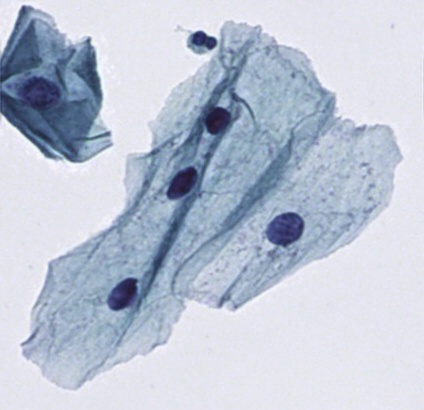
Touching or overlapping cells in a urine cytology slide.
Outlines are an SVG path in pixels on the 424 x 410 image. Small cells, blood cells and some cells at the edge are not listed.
1. Superficial squamous cell: d="M24 5L0 58L2 113L48 158L66 159L75 163L86 161L104 152L112 144L110 129L100 120L102 85L93 43L88 37L71 43L61 33L50 14Z"
2. Superficial squamous cell: d="M256 25L238 28L226 18L222 19L221 41L212 59L181 88L165 97L160 113L148 128L150 149L135 162L130 160L126 163L125 210L148 230L187 242L210 240L242 229L238 227L248 223L313 156L323 136L339 119L337 96L319 81L309 58L297 49L274 43L269 34L257 31Z"
3. Superficial squamous cell: d="M262 36L246 39L232 52L227 80L192 119L187 121L182 117L181 91L173 93L163 111L152 121V149L147 153H131L126 157V209L109 228L49 263L44 288L32 309V329L22 345V353L39 366L46 378L62 388L75 391L108 368L163 345L172 334L186 301L194 291L196 281L208 263L217 256L232 233L254 215L267 194L288 179L295 165L332 123V109L311 111L303 117H297L282 102L279 92L280 68L273 49L264 43Z"
4. Superficial squamous cell: d="M389 126L358 125L350 119L336 117L333 113L312 115L294 127L290 139L272 165L211 229H205L203 225L210 213L212 199L207 195L196 199L184 212L180 224V240L183 247L175 254L170 266V283L176 293L215 309L234 311L304 265L332 254L354 240L368 223L390 205L394 189V169L402 156L396 137Z"
Cells identified: 4 superficial squamous cells.